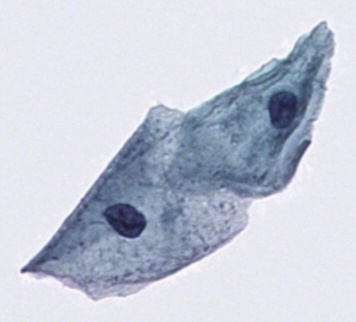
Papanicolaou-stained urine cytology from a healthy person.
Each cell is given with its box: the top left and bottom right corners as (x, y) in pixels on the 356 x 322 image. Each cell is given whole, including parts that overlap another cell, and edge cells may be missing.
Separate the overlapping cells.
Cells identified: 2 superficial squamous cells.
Superficial squamous cells: (166, 23), (334, 199); (22, 105), (250, 301)